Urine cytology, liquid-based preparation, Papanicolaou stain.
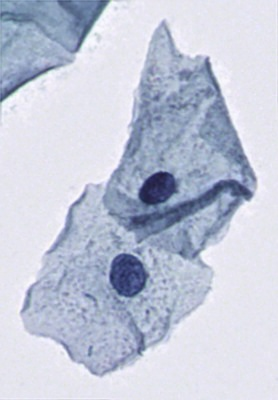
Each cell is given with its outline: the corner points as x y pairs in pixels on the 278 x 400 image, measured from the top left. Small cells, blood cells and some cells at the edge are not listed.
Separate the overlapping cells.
Cells identified: 2 superficial squamous cells.
Superficial squamous cell at [162 22 149 44 143 73 135 90 133 119 123 158 103 188 103 208 109 216 136 237 153 238 161 246 183 258 195 258 203 249 217 244 224 236 238 207 255 193 257 178 233 128 209 59 203 54 181 54 175 45 168 22]
Superficial squamous cell at [110 181 87 183 81 194 71 202 64 227 42 258 36 278 27 289 20 312 21 322 29 335 48 337 63 347 76 365 86 368 95 377 118 371 168 344 178 324 210 299 214 284 214 271 202 258 190 232 180 222 176 209 155 201 130 197]